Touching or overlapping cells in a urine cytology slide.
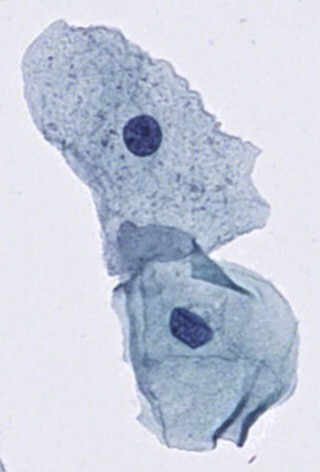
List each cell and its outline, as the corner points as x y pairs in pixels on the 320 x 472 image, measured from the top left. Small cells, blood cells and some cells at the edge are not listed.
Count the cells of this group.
2 superficial squamous cells.
Superficial squamous epithelial cell at [28 46 22 60 26 103 40 134 62 152 70 168 86 182 94 194 102 226 104 263 110 274 128 278 148 264 176 262 194 254 210 252 230 244 234 238 257 230 268 222 270 208 252 182 254 162 260 154 258 146 221 129 218 120 207 113 202 96 191 89 182 76 177 75 170 63 149 56 116 28 78 28 62 20 50 24]
Superficial squamous epithelial cell at [126 227 120 232 110 253 109 269 112 274 121 277 114 286 110 303 122 324 122 352 125 361 134 368 142 400 138 422 154 432 164 446 210 452 222 440 243 446 252 424 265 411 288 400 296 389 300 336 294 312 282 294 265 278 238 264 220 264 210 260 184 231 170 226]